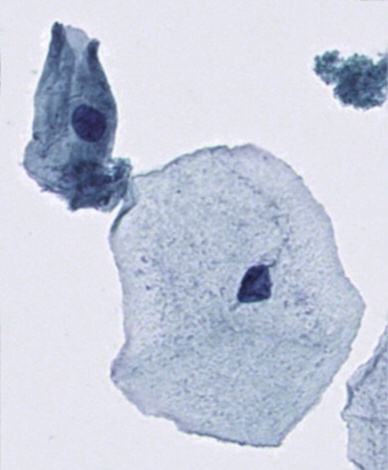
Touching or overlapping cells in a urine cytology slide.
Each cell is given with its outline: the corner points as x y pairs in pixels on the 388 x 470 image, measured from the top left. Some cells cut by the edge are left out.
1. Superficial squamous epithelial cell: [56 23 50 32 48 54 34 95 32 139 25 149 22 164 42 189 60 196 71 209 92 207 101 211 113 211 128 195 132 164 125 157 112 158 118 129 118 113 107 77 101 67 98 43 80 28]
2. Superficial squamous epithelial cell: [204 147 181 155 161 169 139 173 128 181 122 206 108 235 108 243 122 283 124 343 110 367 110 378 144 414 170 419 184 433 251 447 278 447 297 422 320 403 324 391 340 367 348 361 364 313 364 301 340 265 329 217 290 165 252 143 236 147]
Cells identified: 2 superficial squamous cells.